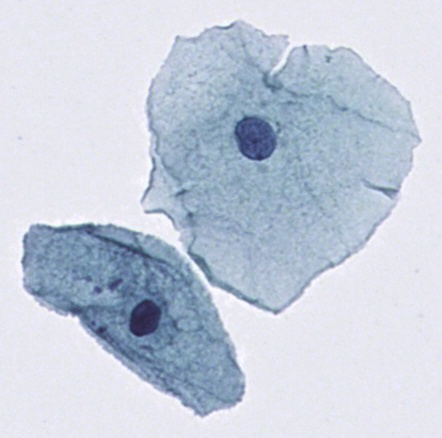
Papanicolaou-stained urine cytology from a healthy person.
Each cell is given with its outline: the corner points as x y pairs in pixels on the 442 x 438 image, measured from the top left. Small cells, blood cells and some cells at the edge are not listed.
- [236 21 231 25 212 27 199 36 177 37 171 55 154 79 147 97 147 123 151 133 153 167 147 191 141 199 141 209 149 215 159 213 174 224 184 247 211 285 269 313 281 313 301 297 315 277 343 263 368 242 380 222 398 202 403 180 413 165 413 151 421 139 407 99 364 64 355 51 346 47 330 49 321 45 296 47 286 57 280 69 275 71 274 67 288 46 287 37 267 35 243 21]: superficial squamous cell
- [29 229 23 239 23 287 43 307 77 318 83 329 106 352 157 390 179 399 197 415 209 415 241 402 247 382 237 360 235 344 223 325 211 291 193 266 173 245 153 235 131 231 119 225 34 225]: superficial squamous cell
In this view: 2 superficial squamous cells.